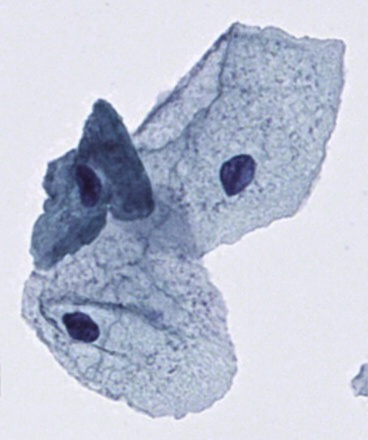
Urine cytology, liquid-based preparation, Papanicolaou stain.
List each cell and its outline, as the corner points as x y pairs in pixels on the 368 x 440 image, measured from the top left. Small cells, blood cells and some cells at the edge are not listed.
- [343 41 296 38 275 26 256 28 242 22 230 26 174 90 159 96 142 124 134 131 131 143 138 168 130 178 112 180 112 216 125 222 144 224 150 242 157 249 190 258 202 258 218 246 234 244 244 234 297 213 318 182 326 156 326 145 336 126 344 89 346 44]: superficial squamous cell
- [97 100 84 126 78 151 106 182 108 207 113 216 126 222 140 222 154 212 156 202 152 186 117 112 110 103]: superficial squamous cell
- [79 148 52 161 42 182 46 200 42 204 42 216 34 222 30 238 30 254 36 268 48 268 62 256 86 245 98 236 107 222 110 186 91 157]: superficial squamous cell
- [107 216 92 230 76 230 63 253 46 264 36 265 36 270 25 282 22 317 51 349 67 373 86 388 106 398 122 400 135 411 156 418 184 418 187 414 207 409 228 392 234 382 238 363 234 344 228 333 226 302 211 281 208 270 192 252 190 227 186 218 179 214 173 223 162 225 152 216 139 220]: superficial squamous cell
In this view: 4 superficial squamous cells.